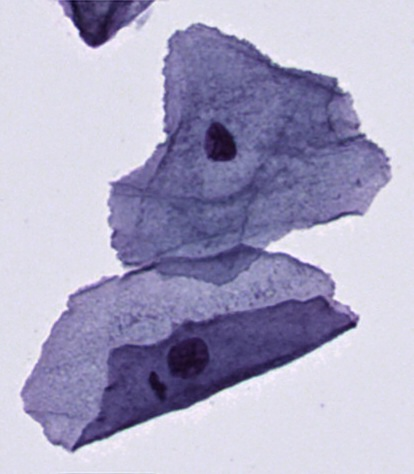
Urine cytology, liquid-based preparation, Papanicolaou stain.
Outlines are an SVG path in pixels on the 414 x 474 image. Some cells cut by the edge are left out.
- d="M198 23L175 33L169 41L163 65V130L167 140L155 149L145 164L111 185L107 200V224L111 233L109 243L126 269H153L168 277H195L210 283H226L246 270L262 248L291 230L307 229L340 217L363 215L377 193L390 181L391 167L382 148L361 133V124L355 113L353 100L347 91L342 90L337 80L309 71L280 67L245 39Z": superficial squamous epithelial cell
- d="M359 317L347 305L334 298L335 285L324 270L286 253H266L252 246L240 245L209 257H169L152 268L105 277L74 292L67 303L66 311L57 319L43 344L39 362L23 385V407L29 416L41 423L51 443L75 451L91 441L104 439L159 415L185 409L243 380L286 365L355 328L359 324Z": superficial squamous epithelial cell
2 superficial squamous cells.